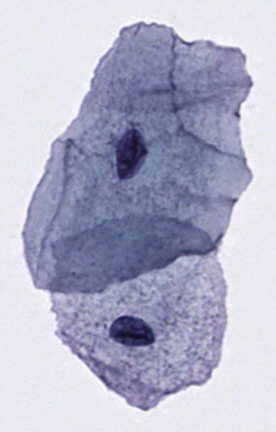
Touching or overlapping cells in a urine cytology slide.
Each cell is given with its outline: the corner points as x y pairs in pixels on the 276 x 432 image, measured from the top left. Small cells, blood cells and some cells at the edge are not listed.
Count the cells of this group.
2 superficial squamous cells.
1. Superficial squamous cell: [242 51 229 46 218 46 207 40 185 42 170 27 150 22 131 24 118 34 114 46 106 52 94 70 90 92 84 96 77 118 51 145 44 172 28 206 22 240 26 262 36 287 53 294 91 294 113 282 168 266 182 256 212 254 227 232 230 213 238 196 252 180 238 134 238 108 252 88 252 81 246 70 246 57]
2. Superficial squamous cell: [164 214 137 214 105 222 71 241 64 250 60 268 50 290 50 303 56 315 56 336 106 386 120 394 127 403 142 410 154 408 164 397 184 388 206 384 222 356 222 340 228 326 228 289 215 244 196 226]